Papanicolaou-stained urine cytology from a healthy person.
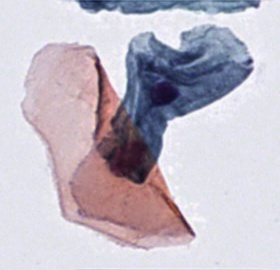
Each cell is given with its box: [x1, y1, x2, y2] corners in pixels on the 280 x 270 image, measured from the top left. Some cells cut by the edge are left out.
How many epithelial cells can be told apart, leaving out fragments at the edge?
Cells identified: 2 superficial squamous cells.
Superficial squamous cells: [98, 25, 254, 179]; [21, 40, 194, 250]